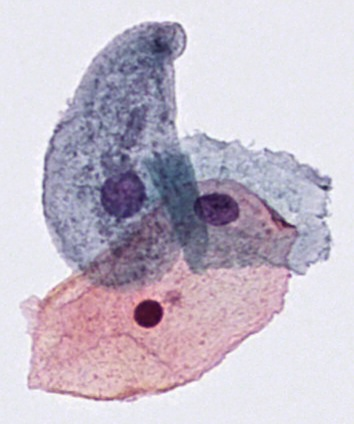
Urine cytology, liquid-based preparation, Papanicolaou stain.
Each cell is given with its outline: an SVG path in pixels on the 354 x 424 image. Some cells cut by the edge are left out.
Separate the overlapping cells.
Cells identified: 3 superficial squamous cells.
- d="M175 22H143L125 30L101 50L89 65L72 101L58 120L43 158L41 203L51 241L71 269L93 286L104 290L130 292L158 279L179 259L186 238L197 225L195 173L191 162L178 148L175 130L177 106L173 63L187 44L184 28Z": superficial squamous epithelial cell
- d="M153 157L151 170L161 189L163 209L171 224L173 239L195 270L201 272L215 268L273 264L301 276L311 266L329 258L331 235L325 220L329 212V194L333 183L327 176L302 164L290 153L272 150L253 152L239 142H223L197 132L159 151Z": superficial squamous epithelial cell
- d="M296 225L285 221L259 196L231 182L215 177H202L172 186L143 217L72 265L50 292L23 300L22 311L32 336L26 386L104 402L151 399L200 382L199 379L218 369L234 348L258 328L273 320L281 310L288 261L299 240Z": superficial squamous epithelial cell